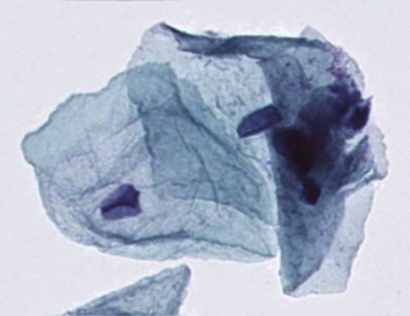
Urine cytology, liquid-based preparation, Papanicolaou stain.
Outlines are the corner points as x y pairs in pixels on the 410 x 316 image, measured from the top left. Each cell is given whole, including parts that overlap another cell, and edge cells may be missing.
1. Superficial squamous epithelial cell: [155 23 141 36 125 74 127 94 144 124 158 181 163 188 179 196 217 201 258 218 276 221 281 244 283 290 293 298 309 293 333 234 345 221 352 220 358 224 367 213 367 193 354 193 353 188 362 184 383 164 378 148 361 146 359 143 351 148 347 146 349 141 358 136 362 137 369 125 371 105 363 94 363 74 350 55 324 39 314 28 307 28 294 38 220 36 215 32 189 34 164 22]
2. Superficial squamous epithelial cell: [23 138 23 155 35 169 43 205 50 219 64 235 79 244 93 246 111 256 155 262 172 262 185 258 266 262 277 254 277 238 273 228 275 207 267 179 236 151 218 126 199 111 195 98 182 86 169 64 131 66 127 72 113 78 101 91 67 98 45 124]
3. Superficial squamous epithelial cell: [373 124 366 125 351 147 347 147 347 140 339 130 314 114 306 114 293 122 281 122 267 136 273 163 277 234 281 244 281 284 283 292 291 298 309 294 341 294 349 282 351 264 363 242 363 226 373 202 373 184 387 175 387 153 381 130]
Cells identified: 3 superficial squamous cells.